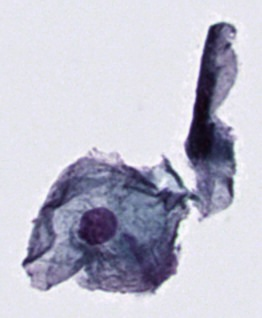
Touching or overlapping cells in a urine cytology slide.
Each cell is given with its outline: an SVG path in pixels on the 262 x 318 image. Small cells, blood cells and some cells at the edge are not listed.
- d="M222 21L213 23L207 32L193 120L183 147L195 177L191 199L204 215H212L228 208L235 194V135L228 124L218 117L217 109L237 79L239 60L233 51L237 29Z": superficial squamous cell
- d="M91 151L62 170L53 183L32 224L27 253L21 267L37 291H47L58 283L75 279L79 286L92 291L151 295L172 277L179 267L177 229L188 216L189 201L182 191L160 188L154 170L135 169L126 165L117 154L103 155L98 151Z": superficial squamous cell
In this view: 2 superficial squamous cells.